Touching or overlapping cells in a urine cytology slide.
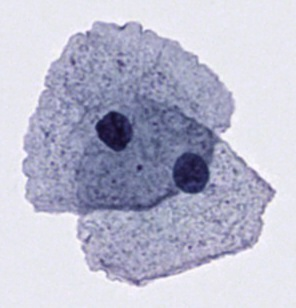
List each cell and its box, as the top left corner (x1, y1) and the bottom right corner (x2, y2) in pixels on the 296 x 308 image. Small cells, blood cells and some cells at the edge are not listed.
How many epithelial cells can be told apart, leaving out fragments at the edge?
2 superficial squamous cells.
Superficial squamous cells: x1=22, y1=22, x2=236, y2=217; x1=76, y1=102, x2=276, y2=286